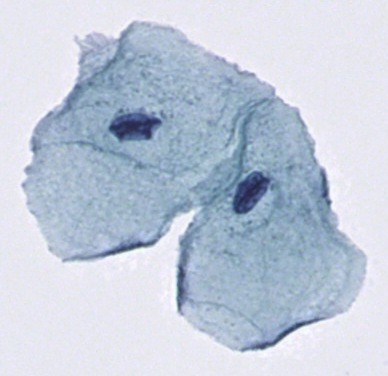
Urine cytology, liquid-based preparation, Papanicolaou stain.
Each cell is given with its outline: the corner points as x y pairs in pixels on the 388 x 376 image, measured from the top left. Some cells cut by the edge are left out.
- [272 86 262 82 252 72 190 42 182 32 172 26 137 20 125 29 118 40 112 40 103 34 86 36 80 50 78 80 62 104 41 119 30 140 34 158 26 170 24 194 28 210 37 219 50 251 65 262 93 262 98 258 128 252 134 248 150 247 170 230 172 220 176 216 210 204 234 188 244 172 242 148 254 120 276 99]: superficial squamous cell
- [278 96 268 96 244 112 238 130 238 147 230 158 223 160 211 171 196 194 198 209 178 243 176 288 179 312 194 328 236 352 267 350 292 330 344 313 360 292 366 274 366 257 338 227 338 216 330 204 327 174 316 162 314 140 297 109 283 103]: superficial squamous cell
Cells identified: 2 superficial squamous cells.